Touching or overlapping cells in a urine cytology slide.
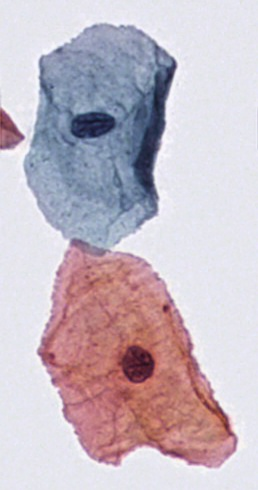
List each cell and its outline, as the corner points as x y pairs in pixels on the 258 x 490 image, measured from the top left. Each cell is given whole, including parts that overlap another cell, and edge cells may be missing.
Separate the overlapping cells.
In this view: 2 superficial squamous cells.
Superficial squamous cell at [101 23 86 28 67 44 41 57 39 107 31 149 25 157 25 173 40 211 57 231 72 241 83 241 99 249 111 249 125 236 134 233 147 219 155 217 159 211 159 195 155 188 155 163 165 130 165 103 177 62 151 37 133 25 117 27]
Superficial squamous cell at [73 239 55 271 51 291 51 317 43 329 37 348 38 356 61 395 64 420 73 427 87 455 105 465 115 467 135 449 155 447 171 458 191 465 221 467 236 451 239 439 228 414 219 405 209 379 197 362 193 339 166 283 146 260 137 255 122 251 105 251 88 242]